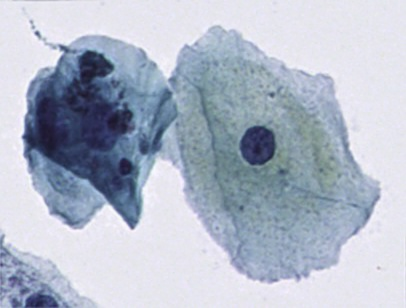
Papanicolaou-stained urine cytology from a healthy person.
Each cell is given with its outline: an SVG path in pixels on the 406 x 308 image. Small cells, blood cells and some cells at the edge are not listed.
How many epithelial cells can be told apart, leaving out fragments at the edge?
In this view: 3 superficial squamous cells.
- d="M84 35L71 43L57 69L41 83L35 94V133L31 147L58 161L77 176L92 182L115 207L127 226L134 229L142 217L141 190L158 157L163 134L177 117L176 107L164 76L142 49L118 37Z": superficial squamous epithelial cell
- d="M41 67L32 77L27 93V111L24 117L26 165L32 184L46 204L49 215L70 227L80 229L91 221L123 185L133 159L134 143L133 139L124 133L119 115L110 104V89L107 83L84 73L61 71L56 67Z": superficial squamous epithelial cell
- d="M211 27L195 44L184 46L180 50L177 66L169 78L167 96L155 113L149 143L157 154L181 170L185 182V199L200 217L211 238L226 249L236 271L255 281L272 284L278 280H299L316 270L329 269L339 262L342 246L355 232L360 231L381 194L378 182L362 172L349 151L347 126L336 100L335 83L330 75L293 70L281 61L268 57L235 30Z": superficial squamous epithelial cell